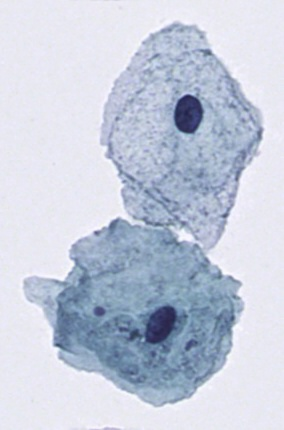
Touching or overlapping cells in a urine cytology slide.
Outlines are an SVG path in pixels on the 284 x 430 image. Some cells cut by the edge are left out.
Superficial squamous cell at d="M177 21L146 38L125 72L116 79L104 107L100 141L118 170L127 214L152 227H172L187 233L203 248L212 249L224 235L226 221L236 203L240 175L256 157L262 143L264 119L260 110L246 99L238 81L213 54L203 31L194 25Z"
Superficial squamous cell at d="M25 281L24 291L27 297L43 307L52 323L53 345L66 365L80 371L100 373L126 392L136 394L151 405H169L190 398L222 369L232 349L234 325L244 311V303L238 292L240 282L219 270L197 244L181 240L176 231L166 227H144L124 219H117L70 248L68 255L74 263V269L67 280L30 277Z"
2 superficial squamous cells.